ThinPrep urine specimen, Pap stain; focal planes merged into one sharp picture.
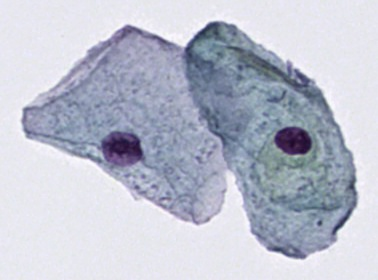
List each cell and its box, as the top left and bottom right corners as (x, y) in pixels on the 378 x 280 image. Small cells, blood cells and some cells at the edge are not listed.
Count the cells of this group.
Cells identified: 2 superficial squamous cells.
Superficial squamous cells: (183, 21), (359, 260); (21, 26), (249, 224)